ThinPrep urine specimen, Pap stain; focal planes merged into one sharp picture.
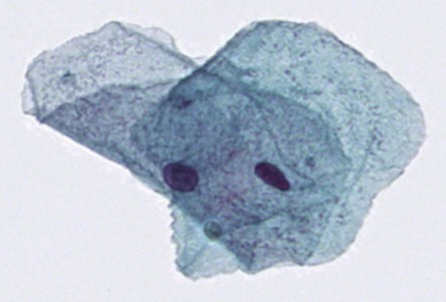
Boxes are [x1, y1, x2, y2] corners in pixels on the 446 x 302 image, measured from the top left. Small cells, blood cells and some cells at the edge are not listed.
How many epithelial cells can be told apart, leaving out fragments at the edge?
Cells identified: 2 superficial squamous cells.
Superficial squamous cells: [21, 21, 313, 227]; [131, 21, 425, 273]